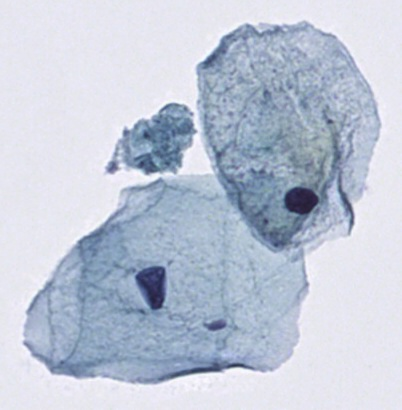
Papanicolaou-stained urine cytology from a healthy person.
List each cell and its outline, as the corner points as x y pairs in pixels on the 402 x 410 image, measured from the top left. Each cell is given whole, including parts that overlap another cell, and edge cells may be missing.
1. Superficial squamous epithelial cell: [305 21 292 25 241 25 223 37 212 54 196 67 199 84 197 119 202 146 218 181 252 233 267 249 278 253 312 251 331 239 345 237 351 232 355 222 353 203 365 191 369 163 381 127 375 97 345 45 334 35 323 33]
2. Urothelial cell: [191 106 187 103 165 105 129 125 119 141 124 162 149 173 170 172 178 166 179 175 181 166 195 145 195 117]
3. Superficial squamous epithelial cell: [303 211 290 200 286 183 280 177 264 171 239 177 179 175 162 177 146 185 126 187 121 191 119 205 111 217 75 244 44 288 31 301 23 329 24 345 51 372 80 379 107 377 125 383 156 385 185 375 223 371 231 367 275 371 291 356 299 341 299 315 309 291 305 270 307 250 302 238 305 230]
2 superficial squamous cells and 1 urothelial cell.